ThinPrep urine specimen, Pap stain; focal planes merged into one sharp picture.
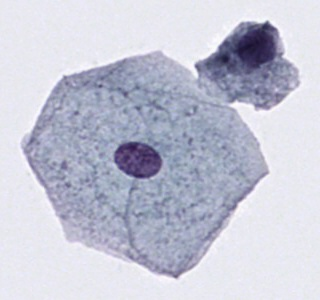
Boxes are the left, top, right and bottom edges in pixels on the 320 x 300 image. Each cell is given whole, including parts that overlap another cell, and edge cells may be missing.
Superficial squamous epithelial cell at left=196, top=22, right=300, bottom=110
Superficial squamous epithelial cell at left=22, top=52, right=268, bottom=278
2 superficial squamous cells.